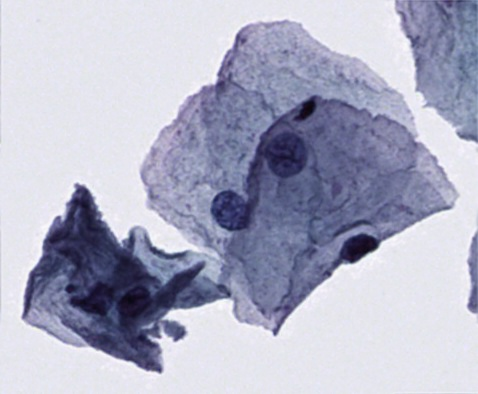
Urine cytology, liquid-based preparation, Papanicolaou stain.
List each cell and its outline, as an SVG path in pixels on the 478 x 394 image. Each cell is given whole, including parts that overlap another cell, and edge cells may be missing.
Superficial squamous epithelial cell at d="M242 29L235 36L232 51L219 66L215 85L199 94V108L212 155L210 179L222 195L259 215L285 218L296 213L308 214L314 219L312 239L320 244L341 236L360 221L373 218L379 210L402 195L409 187L419 156L415 111L402 96L381 81L368 65L326 49L293 23Z"
Superficial squamous epithelial cell at d="M204 83L183 100L173 121L163 126L141 162V180L148 192L147 207L159 219L174 225L182 237L189 240L199 252L222 262L231 271L250 303L260 314L269 318L280 309L296 276L309 263L317 247L312 235V217L320 199L321 183L316 171L313 142L322 129L293 128L274 113L262 92L244 93L238 84L229 81Z"
Superficial squamous epithelial cell at d="M396 121L387 117L375 119L363 109H350L333 101L311 98L263 133L260 149L247 175L249 201L240 215L233 244L223 263L221 291L233 302L235 318L239 325L264 327L271 331L274 338L278 337L300 305L312 293L325 286L341 267L356 263L376 251L408 225L455 207L459 199L457 190L452 187L445 170L437 164L434 152L418 145L410 133Z"
Superficial squamous epithelial cell at d="M76 181L64 219L59 214L53 221L40 247L42 260L26 279L23 320L26 325L46 333L61 346L74 349L85 347L131 368L154 372L160 376L163 373L164 360L157 343L164 338L179 342L187 334L183 325L166 320L168 312L171 309L202 308L225 300L231 289V270L225 263L192 249L178 253H162L153 247L148 231L142 226H130L127 229V239L121 244L102 220L90 189Z"
4 superficial squamous cells.